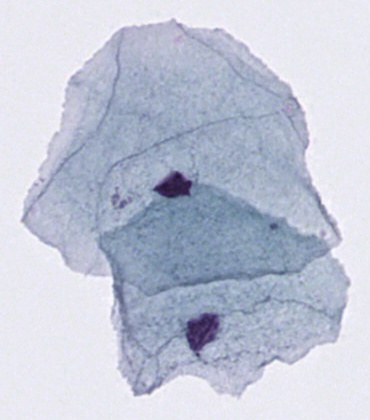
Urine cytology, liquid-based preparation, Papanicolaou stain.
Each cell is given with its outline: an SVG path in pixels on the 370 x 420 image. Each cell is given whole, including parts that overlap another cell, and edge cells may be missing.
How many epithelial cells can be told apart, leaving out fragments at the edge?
In this view: 2 superficial squamous cells.
1. Superficial squamous epithelial cell: d="M118 31L67 82L59 130L49 143L47 158L40 168L37 182L29 190L25 200L22 222L34 235L59 250L67 266L75 272L87 276H103L107 272H113L117 278L147 294H154L170 286L207 282L228 276L295 274L340 243L339 227L323 208L305 166V150L309 146L305 113L294 98L291 88L283 80H279L241 42L221 28H189L170 21L147 26H130Z"
2. Superficial squamous epithelial cell: d="M186 184L154 199L129 222L104 237L103 248L113 272L111 321L117 334V365L121 376L127 380L135 396H147L169 380L190 374L207 381L217 393L237 398L259 380L271 362L276 360L285 364L297 363L312 348L320 344H331L338 339L349 292V276L338 259L328 254L319 242L297 232L280 218L249 206L217 188Z"